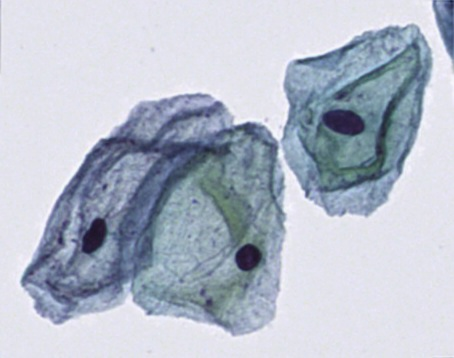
Touching or overlapping cells in a urine cytology slide.
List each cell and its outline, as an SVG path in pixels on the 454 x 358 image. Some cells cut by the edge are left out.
- d="M415 24L367 31L350 40L341 49L319 57L295 59L287 66L283 89L289 101V117L281 136L283 156L308 197L328 215L342 217L372 214L387 200L403 173L405 159L417 137L423 113L425 88L433 68L430 47Z": superficial squamous cell
- d="M226 106L206 93L143 101L135 107L124 124L90 150L53 206L41 244L37 247L30 266L21 275V287L31 295L39 314L60 325L79 315L99 313L118 307L125 301L131 281L149 269L155 260V233L168 199L197 171L203 161L219 154L233 127L231 113Z": superficial squamous cell
- d="M263 126L245 123L204 141L179 144L171 148L135 190L115 223V239L131 275V299L147 314L158 317H184L217 325L232 335H248L265 327L275 318L281 284V252L285 242V173L279 161V145Z": superficial squamous cell
In this view: 3 superficial squamous cells.